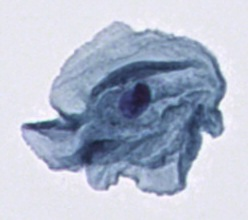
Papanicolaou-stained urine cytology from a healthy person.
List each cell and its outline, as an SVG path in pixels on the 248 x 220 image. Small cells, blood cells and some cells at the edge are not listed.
1. Superficial squamous cell: d="M207 63L145 62L122 67L103 75L91 89L83 118L77 126L79 146L85 159L92 166L93 163L136 164L177 156L197 135L202 115L220 87Z"
2. Superficial squamous cell: d="M114 22L74 52L50 89V104L57 112V117L46 122L24 125L22 137L51 169L90 172L99 168H111L117 178L134 180L139 189L146 192L178 194L184 190L189 168L198 154L203 134L218 136L224 130L218 104L224 97L226 82L214 54L193 39L172 36L159 30L135 32L128 24Z"
2 superficial squamous cells.